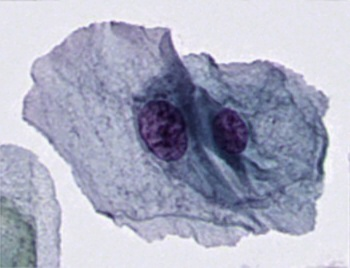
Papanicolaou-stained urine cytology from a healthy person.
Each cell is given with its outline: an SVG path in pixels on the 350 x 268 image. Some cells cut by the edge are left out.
- d="M167 66L137 100L135 132L144 149L157 162L189 182L209 200L223 206L243 208L259 216L270 229L294 236L310 233L317 219L315 202L322 194L325 184L323 164L329 146V135L323 116L329 108L327 97L293 70L269 60L219 64L201 52L179 58Z": superficial squamous cell
- d="M35 61L31 69L33 88L27 92L21 110L23 120L39 130L59 155L67 160L81 192L99 214L115 225L133 229L147 242H157L169 236H181L206 248H231L244 236L264 234L271 230L285 234H306L314 228L317 222L315 201L321 194L322 178L320 186L317 188H301L277 194L245 179L233 183L225 176L223 168L215 162L205 145L212 111L211 102L176 54L173 38L167 29L161 26L144 28L125 22H101L75 30L67 40Z": superficial squamous cell
2 superficial squamous cells.